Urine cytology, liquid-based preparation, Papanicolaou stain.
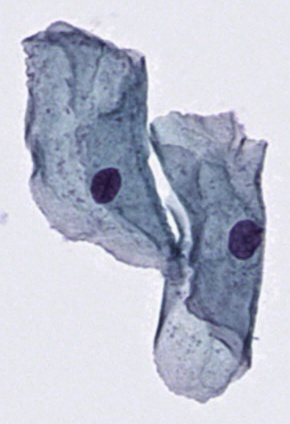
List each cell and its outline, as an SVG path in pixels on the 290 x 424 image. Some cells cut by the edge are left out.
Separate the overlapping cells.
In this view: 2 superficial squamous cells.
- d="M27 36L21 44L25 54L29 92L25 113V144L33 160L29 189L36 204L51 226L71 240L95 242L113 258L131 266L155 268L165 276L181 275L187 270V251L167 224L155 175L149 166L151 143L147 133V66L143 54L136 50L121 49L87 30L63 21L53 22L46 31Z": superficial squamous cell
- d="M230 108L200 112L168 110L153 116L146 123L145 133L151 153L164 176L165 188L159 201L147 202L140 199L118 202V208L154 244L164 261V307L155 339L156 355L162 374L176 394L202 405L208 404L228 386L229 395L246 378L255 364L256 316L267 263L265 165L268 141L264 136L250 133L240 115Z": superficial squamous cell